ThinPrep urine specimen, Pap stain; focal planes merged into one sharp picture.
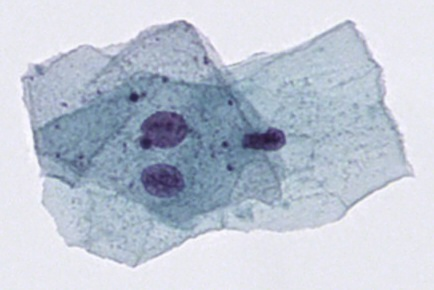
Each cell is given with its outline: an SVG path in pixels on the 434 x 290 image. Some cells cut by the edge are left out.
Superficial squamous cell at d="M33 59L23 78V105L31 119L37 157L44 176H54L73 184L111 191L146 209L171 229L193 225L206 211L248 201L266 205L280 197L284 167L282 154L269 139L248 92L229 73L208 38L197 26L185 20L165 22L145 27L123 41L103 47L77 45L52 57Z"
Superficial squamous cell at d="M353 19L341 21L319 36L280 52L260 51L245 59L216 66L195 80L183 98L180 123L167 170L154 198V208L160 217L203 233L225 230L271 233L326 226L342 221L354 205L374 191L414 176L415 166L406 153V137L399 131L398 122L384 105L388 92L386 74L371 60V50Z"
Superficial squamous cell at d="M234 93L215 85H191L162 72L145 71L122 80L100 100L41 131L38 135V149L44 179L45 212L56 223L67 244L102 261L137 270L180 245L223 226L229 197L243 172L251 163L263 159L269 153L267 145Z"
Cells identified: 3 superficial squamous cells.